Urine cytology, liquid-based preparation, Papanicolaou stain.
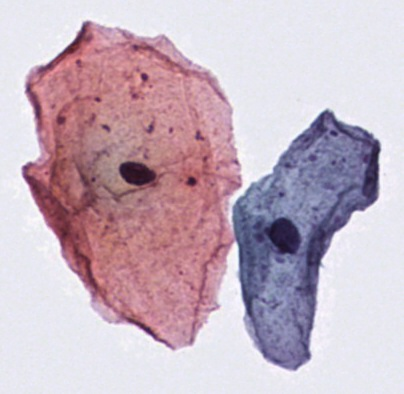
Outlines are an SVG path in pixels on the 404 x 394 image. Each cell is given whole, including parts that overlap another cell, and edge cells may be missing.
Superficial squamous epithelial cell at d="M88 21L82 25L76 39L56 59L28 71L26 95L34 110L36 135L42 154L36 161H30L21 168V177L29 186L44 217V223L58 237L66 265L87 289L92 309L108 323L132 325L162 345L172 349H185L194 343L207 318L220 305V286L228 268L229 251L236 241L232 225V198L242 185V173L234 140L232 107L213 73L186 59L166 35L142 37L126 29L102 27Z"
Superficial squamous epithelial cell at d="M329 111L321 113L310 127L290 143L273 171L249 186L238 197L232 211L240 257V295L244 303V329L265 360L276 367L292 371L310 361V335L316 313L320 266L332 243V237L347 224L352 213L368 209L378 199L380 191L379 141L362 127L338 121Z"
2 superficial squamous cells.